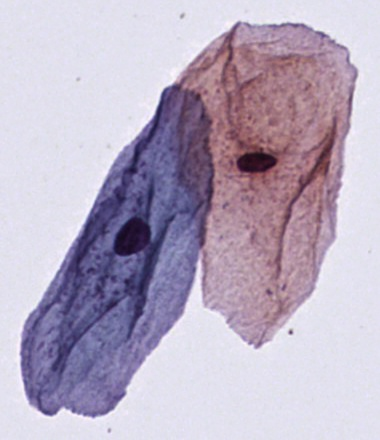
ThinPrep urine specimen, Pap stain; focal planes merged into one sharp picture.
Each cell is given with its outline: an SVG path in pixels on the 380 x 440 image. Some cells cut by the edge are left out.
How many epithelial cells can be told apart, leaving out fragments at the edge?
Cells identified: 2 superficial squamous cells.
Superficial squamous epithelial cell at d="M308 24L285 23L270 26L248 24L243 20L233 24L180 77L169 101L173 112L171 135L182 180L198 197L203 257V301L208 308L217 310L238 337L251 346L261 345L269 340L312 295L318 284L325 253L337 240L338 196L345 169L347 135L352 129L351 111L358 76L351 66L347 49L326 32Z"
Superficial squamous epithelial cell at d="M180 82L165 89L153 119L120 152L112 164L80 234L67 252L40 304L24 322L20 349L24 391L28 402L47 416H54L64 408L82 416L108 414L125 395L129 382L146 356L156 348L184 311L206 232V217L214 190V158L210 148L212 120L208 108L197 93Z"